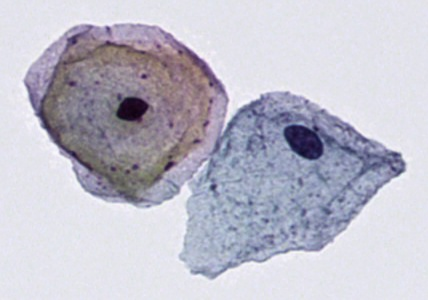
ThinPrep urine specimen, Pap stain; focal planes merged into one sharp picture.
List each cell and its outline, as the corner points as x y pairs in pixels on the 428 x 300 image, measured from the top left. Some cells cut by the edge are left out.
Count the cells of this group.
2 superficial squamous cells.
- [70 29 35 61 24 78 24 85 40 124 52 142 72 163 74 174 86 192 103 200 127 202 140 208 152 208 176 197 183 185 207 161 220 141 228 108 226 89 200 56 172 38 164 29 142 24 116 24 106 28 79 24]: superficial squamous epithelial cell
- [406 164 400 155 364 137 316 103 290 92 268 92 242 106 231 117 210 160 193 178 190 184 192 194 186 201 188 222 180 258 191 273 204 278 216 278 245 262 262 262 292 250 321 250 348 228 357 213 384 184 406 170]: superficial squamous epithelial cell